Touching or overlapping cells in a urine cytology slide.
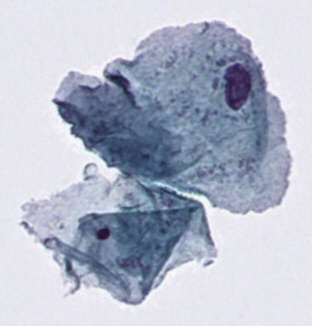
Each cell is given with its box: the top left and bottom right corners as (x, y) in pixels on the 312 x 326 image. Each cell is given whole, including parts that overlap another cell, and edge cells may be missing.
1. Superficial squamous cell: (62, 21), (292, 213)
2. Superficial squamous cell: (20, 168), (218, 305)
Cells identified: 2 superficial squamous cells.